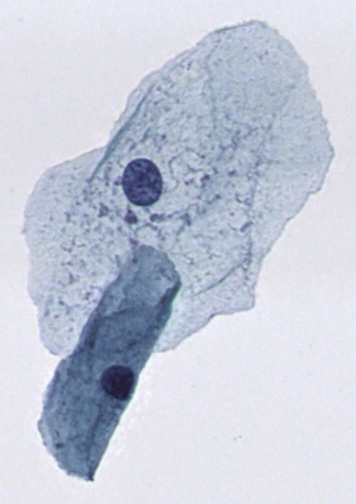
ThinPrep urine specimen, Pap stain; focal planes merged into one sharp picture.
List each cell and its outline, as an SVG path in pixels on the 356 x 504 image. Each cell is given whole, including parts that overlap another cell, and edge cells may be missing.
1. Superficial squamous cell: d="M266 22L248 20L242 24L224 26L210 32L194 47L169 60L143 79L128 96L125 110L106 148L92 150L50 168L35 185L24 212V236L30 249L28 290L40 315V336L52 354L66 356L82 352L106 365L137 366L152 350L166 352L175 349L183 339L204 327L214 316L246 311L254 306V290L261 264L282 234L286 222L304 206L310 195L322 188L326 171L334 156L328 126L309 82L304 60L289 41Z"
2. Superficial squamous cell: d="M148 245L140 244L128 254L122 274L107 290L97 313L84 326L76 350L61 361L44 392V408L38 422L42 439L48 452L63 471L80 480H92L111 436L135 394L138 374L151 351L156 348V342L171 314L172 302L178 289V274L165 255Z"
Cells identified: 2 superficial squamous cells.